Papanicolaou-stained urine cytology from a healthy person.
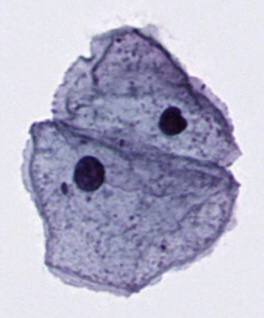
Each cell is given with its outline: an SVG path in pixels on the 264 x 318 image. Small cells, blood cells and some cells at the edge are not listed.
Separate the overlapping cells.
In this view: 2 superficial squamous cells.
1. Superficial squamous cell: d="M110 29L93 38L89 57L75 60L54 93L52 116L61 131L77 143L92 147L103 154L116 182L160 197L178 194L202 174L232 165L240 155V147L234 140L232 120L226 104L214 95L206 83L187 74L179 60L159 42L155 26L148 25L142 29Z"
2. Superficial squamous cell: d="M32 124L23 152L22 181L44 224L46 267L52 275L67 285L129 297L158 282L167 271L186 269L211 253L219 238L234 228L238 221L236 201L240 185L224 167L202 163L189 157L170 155L162 149L148 147L139 143L126 125L88 129L65 119H47Z"